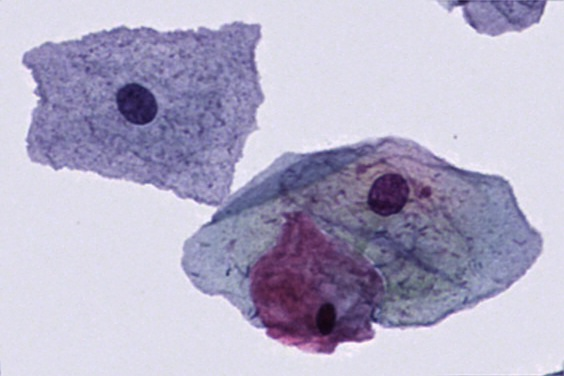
Touching or overlapping cells in a urine cytology slide.
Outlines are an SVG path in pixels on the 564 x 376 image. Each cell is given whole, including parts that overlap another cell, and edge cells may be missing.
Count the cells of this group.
3 superficial squamous cells.
1. Superficial squamous cell: d="M261 28L258 24L230 22L218 30L194 28L160 33L152 28L118 26L111 30L86 34L78 40L46 42L29 50L23 56L22 62L36 80L38 98L28 131L29 157L38 164L57 170H90L106 178H122L138 184H151L200 204L222 205L232 188L234 169L244 150V143L258 128L256 110L264 96L260 88L254 52Z"
2. Superficial squamous cell: d="M543 240L522 214L512 187L502 177L456 168L406 138L383 136L311 154L278 156L264 172L249 181L221 206L206 225L186 240L182 250V270L200 292L226 296L253 320L264 312L270 299L278 291L289 287L302 270L312 268L351 286L378 326L407 330L434 326L451 314L464 312L484 299L503 293L537 260L543 248Z"
3. Superficial squamous cell: d="M285 214L278 224L273 240L252 272L253 304L264 330L282 347L303 356L334 354L346 343L377 337L371 327L389 294L386 277L350 244L306 217L301 210Z"